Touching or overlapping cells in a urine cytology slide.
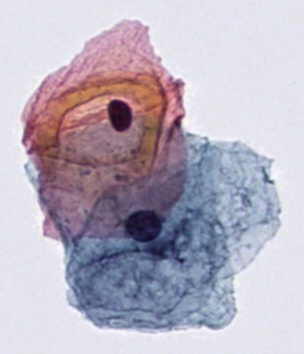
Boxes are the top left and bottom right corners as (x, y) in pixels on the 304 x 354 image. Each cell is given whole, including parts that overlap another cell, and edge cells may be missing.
Superficial squamous cells: (22, 19), (188, 235); (49, 127), (282, 333)
2 superficial squamous cells.